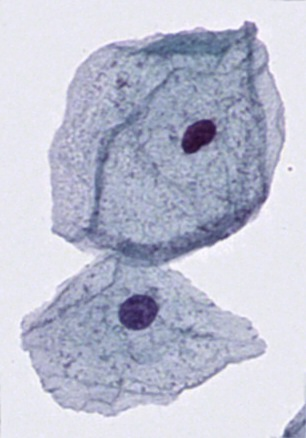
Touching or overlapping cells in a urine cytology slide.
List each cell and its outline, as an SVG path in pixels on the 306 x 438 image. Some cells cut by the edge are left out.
1. Superficial squamous epithelial cell: d="M255 23L248 22L240 29L230 31L193 29L179 33H155L143 39L118 41L97 49L79 65L67 89L65 118L57 129L49 150L51 228L55 235L87 253L113 255L134 267H157L200 248L215 245L257 217L270 192L273 171L285 140V114L273 75L269 71V54L257 37Z"
2. Superficial squamous epithelial cell: d="M19 341L31 360L43 389L60 406L97 415H119L139 405L171 404L185 390L201 385L227 366L255 359L267 350L266 343L250 322L219 309L183 274L167 266L149 249L139 245H127L119 251L105 253L77 275L63 281L47 305L23 317Z"
Cells identified: 2 superficial squamous cells.